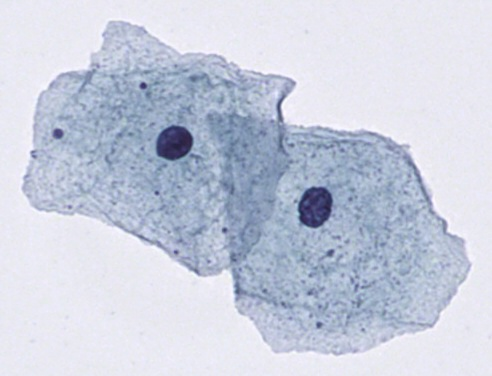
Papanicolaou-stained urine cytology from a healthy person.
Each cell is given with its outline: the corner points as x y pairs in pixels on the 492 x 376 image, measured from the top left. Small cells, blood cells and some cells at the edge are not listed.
- [114 20 106 26 102 48 93 55 88 68 57 76 39 96 34 110 32 150 22 183 24 195 29 203 44 212 98 218 106 224 130 232 150 246 156 246 171 259 200 276 217 276 241 261 255 247 274 208 280 178 288 166 284 146 286 126 280 118 280 107 293 90 294 81 292 78 277 74 260 74 244 70 217 54 176 54 172 48 141 27]: superficial squamous epithelial cell
- [210 111 209 124 222 162 221 197 226 212 227 243 237 288 238 312 258 325 276 354 349 354 368 351 422 334 437 326 449 301 469 275 471 258 466 242 450 231 448 221 436 210 431 189 414 163 409 146 397 146 389 138 369 130 349 130 344 126 327 128 289 125 258 117 232 116]: superficial squamous epithelial cell
Cells identified: 2 superficial squamous cells.